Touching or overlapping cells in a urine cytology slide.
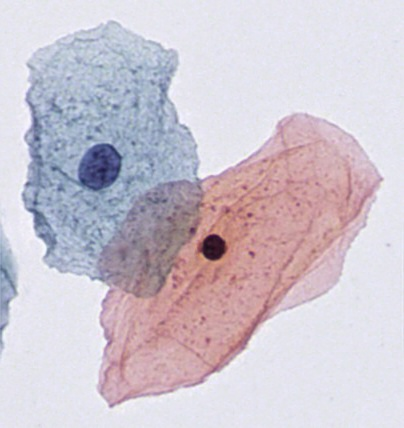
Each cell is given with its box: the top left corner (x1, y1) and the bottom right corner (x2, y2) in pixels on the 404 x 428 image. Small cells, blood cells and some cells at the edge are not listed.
Superficial squamous cell at x1=22, y1=22, x2=204, y2=296
Superficial squamous cell at x1=96, y1=112, x2=382, y2=406
2 superficial squamous cells.